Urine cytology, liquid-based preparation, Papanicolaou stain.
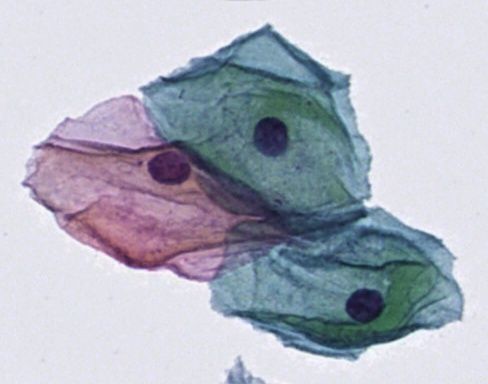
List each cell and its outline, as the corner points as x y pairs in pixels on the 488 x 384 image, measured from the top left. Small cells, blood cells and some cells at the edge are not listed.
- [144 86 140 94 153 124 164 138 177 142 190 152 207 190 224 208 268 220 291 238 324 242 340 235 355 225 363 215 364 202 370 198 372 191 368 180 372 152 365 137 358 132 356 113 350 101 350 78 346 73 329 70 290 44 276 28 263 26 255 32 236 38 231 45 218 50 216 54 194 58 168 76 154 79]: superficial squamous cell
- [27 162 24 187 33 199 51 211 63 231 81 244 102 251 130 268 165 268 187 280 212 282 238 256 253 249 265 235 281 234 286 228 282 216 263 193 222 170 216 162 183 140 168 138 156 116 136 96 127 94 111 98 94 106 84 116 64 119 49 137 38 144]: superficial squamous cell
- [464 295 452 274 454 258 441 241 427 232 406 226 381 208 364 208 361 204 349 202 325 212 303 212 288 208 244 223 230 239 222 272 211 285 210 304 220 315 241 318 259 331 274 335 293 350 354 362 372 346 396 342 422 330 438 330 462 319]: superficial squamous cell
3 superficial squamous cells.